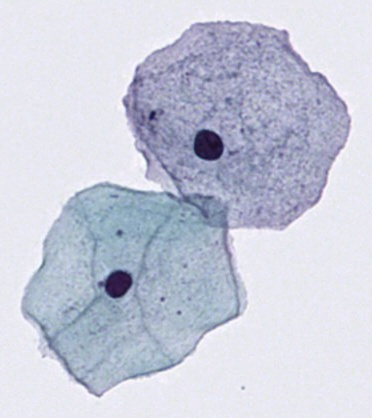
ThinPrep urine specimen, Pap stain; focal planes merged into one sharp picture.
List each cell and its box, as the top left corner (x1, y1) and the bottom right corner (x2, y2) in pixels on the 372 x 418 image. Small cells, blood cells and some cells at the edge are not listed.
Superficial squamous cells: x1=124, y1=21, x2=350, y2=229; x1=22, y1=183, x2=246, y2=397
Cells identified: 2 superficial squamous cells.